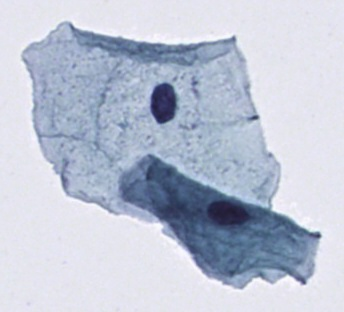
ThinPrep urine specimen, Pap stain; focal planes merged into one sharp picture.
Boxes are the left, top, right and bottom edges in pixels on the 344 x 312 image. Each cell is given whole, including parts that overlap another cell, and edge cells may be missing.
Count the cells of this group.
Cells identified: 2 superficial squamous cells.
- left=22, top=22, right=280, bottom=222: superficial squamous epithelial cell
- left=122, top=156, right=320, bottom=288: superficial squamous epithelial cell